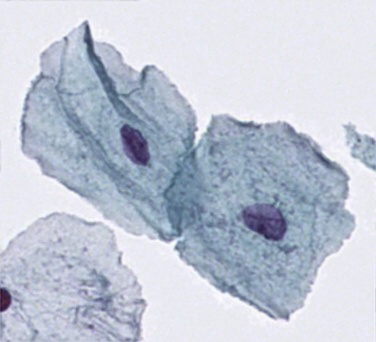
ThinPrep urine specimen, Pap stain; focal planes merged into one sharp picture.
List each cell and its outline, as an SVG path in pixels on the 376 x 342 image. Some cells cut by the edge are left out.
1. Superficial squamous epithelial cell: d="M78 25L73 32L47 48L40 57V73L28 91L22 110V151L34 159L45 174L94 205L107 220L133 235L159 241H174L197 223L206 195V179L196 157V115L180 91L162 71L153 65L139 71L130 69L118 50L106 43L95 42L88 24Z"
2. Superficial squamous epithelial cell: d="M219 114L213 117L201 143L185 160L168 187L166 211L179 235L176 253L217 290L256 307L264 315L284 321L304 305L320 265L327 256L337 252L356 227L354 216L344 205L350 191L348 175L339 164L321 152L313 138L296 131L284 121L258 125Z"
Cells identified: 2 superficial squamous cells.